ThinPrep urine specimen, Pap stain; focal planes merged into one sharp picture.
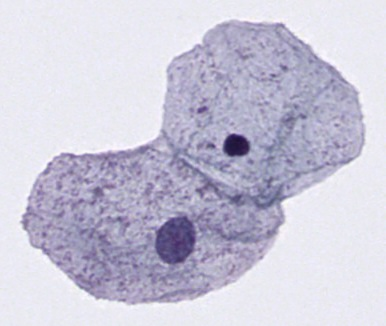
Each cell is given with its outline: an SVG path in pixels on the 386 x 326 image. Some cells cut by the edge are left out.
Superficial squamous cell at d="M227 21L208 30L202 42L169 63L161 140L177 159L185 161L198 173L206 194L235 207L265 209L315 186L357 157L365 141L361 103L353 85L341 77L335 68L319 59L308 44L294 36L283 24Z"
Superficial squamous cell at d="M280 201L269 195L245 192L215 180L162 135L141 147L125 151H103L87 155L63 153L56 156L36 179L21 225L32 246L46 254L73 283L97 299L132 305L175 303L195 299L231 285L258 264L273 247L279 230L283 227L285 213Z"
Cells identified: 2 superficial squamous cells.